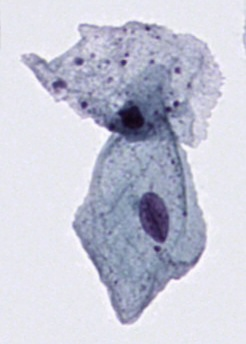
Papanicolaou-stained urine cytology from a healthy person.
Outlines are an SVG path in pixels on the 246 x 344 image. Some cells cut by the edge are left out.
Superficial squamous epithelial cell at d="M18 56L42 83L50 99L66 102L73 97L74 84L55 71L45 59L34 54Z"
Superficial squamous epithelial cell at d="M45 66L43 81L48 90L60 98L68 99L71 108L80 116L134 143L173 140L184 146H199L207 138L210 114L221 97L223 74L211 50L199 38L189 34H177L165 26L137 20L119 26L81 25V38L78 44Z"
Superficial squamous epithelial cell at d="M160 116L121 128L105 142L95 162L89 192L73 220L75 234L107 288L116 318L126 326L138 321L151 300L169 281L186 276L199 262L207 242V224L189 162L181 144Z"
3 superficial squamous cells.